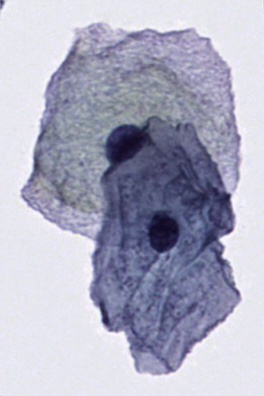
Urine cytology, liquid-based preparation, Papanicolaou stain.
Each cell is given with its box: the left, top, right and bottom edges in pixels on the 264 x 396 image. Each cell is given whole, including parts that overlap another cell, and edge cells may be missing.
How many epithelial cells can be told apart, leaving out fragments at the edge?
In this view: 2 superficial squamous cells.
Superficial squamous cells: left=22, top=22, right=240, bottom=252; left=90, top=118, right=242, bottom=376